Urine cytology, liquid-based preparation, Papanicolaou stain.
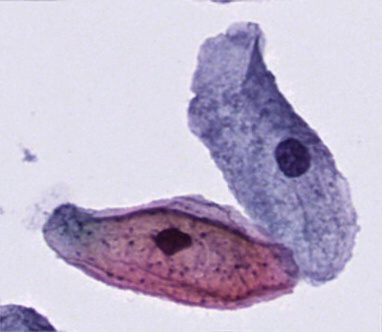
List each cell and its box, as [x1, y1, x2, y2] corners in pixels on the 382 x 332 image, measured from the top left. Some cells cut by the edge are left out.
Superficial squamous cells: [187, 22, 359, 286]; [43, 194, 301, 310]
Cells identified: 2 superficial squamous cells.